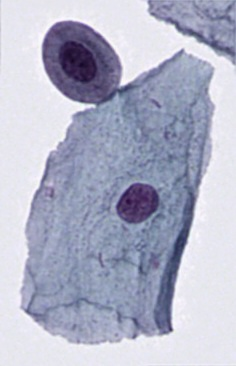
Urine cytology, liquid-based preparation, Papanicolaou stain.
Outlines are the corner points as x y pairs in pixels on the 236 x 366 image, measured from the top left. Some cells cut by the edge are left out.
1. Urothelial cell: [61 21 48 30 42 42 42 59 48 77 63 94 74 101 86 105 99 105 118 90 122 79 121 61 110 43 94 29 77 21]
2. Superficial squamous epithelial cell: [208 61 202 61 188 51 178 52 158 67 122 86 106 100 76 114 61 144 48 153 44 174 34 194 26 221 28 259 20 295 20 307 24 313 48 333 81 345 99 345 139 336 158 337 171 332 176 275 190 235 200 183 212 157 210 129 214 104 208 94 208 87 214 68]
In this view: 1 superficial squamous cell and 1 urothelial cell.